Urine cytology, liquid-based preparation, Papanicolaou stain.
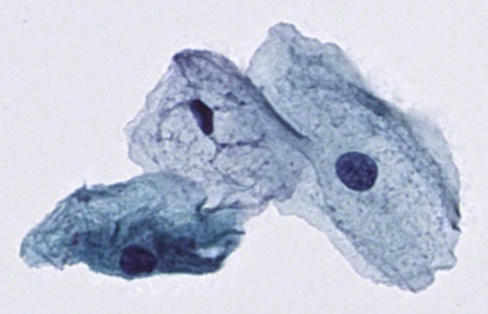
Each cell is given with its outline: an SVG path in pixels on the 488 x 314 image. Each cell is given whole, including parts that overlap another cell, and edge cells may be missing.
- d="M184 49L173 56L159 83L148 93L142 110L127 124L128 155L148 175L180 187L196 206L195 221L200 230L216 231L245 224L270 204L278 203L291 195L308 167L307 143L273 110L264 95L228 57L214 51Z": superficial squamous cell
- d="M276 24L268 31L264 43L256 49L246 69V80L258 108L260 142L268 156V165L262 181L274 207L280 215L300 217L320 230L343 254L352 269L366 279L412 293L426 290L432 285L436 272L450 270L456 264L454 250L460 237V176L442 131L434 121L419 111H402L380 99L368 85L366 77L338 45L305 37L290 23Z": superficial squamous cell
- d="M244 223L230 212L210 207L205 189L198 182L172 171H159L138 175L130 181L115 185L80 187L60 201L54 211L29 232L20 247L24 263L32 267L54 265L58 269H65L70 265L84 263L98 273L122 279H145L155 275H206L220 270L226 259L242 244Z": superficial squamous cell
In this view: 3 superficial squamous cells.